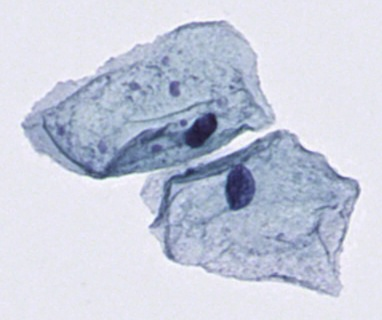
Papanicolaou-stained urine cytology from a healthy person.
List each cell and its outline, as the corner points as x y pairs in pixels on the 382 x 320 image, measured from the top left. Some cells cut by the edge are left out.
1. Superficial squamous epithelial cell: [275 114 263 96 254 51 232 25 218 20 181 25 148 44 133 47 122 55 109 59 93 75 83 80 59 82 31 108 23 121 23 129 38 153 52 158 73 173 91 178 114 178 155 170 187 169 193 161 227 146 242 132 264 132 275 124]
2. Superficial squamous epithelial cell: [147 178 141 194 145 204 155 212 155 219 149 229 160 242 163 254 174 262 197 266 225 278 245 282 282 282 327 296 339 296 342 292 339 258 349 229 351 210 360 196 361 188 355 179 336 173 322 154 305 149 294 134 286 130 274 130 233 154 201 158 193 164 163 170]
2 superficial squamous cells.